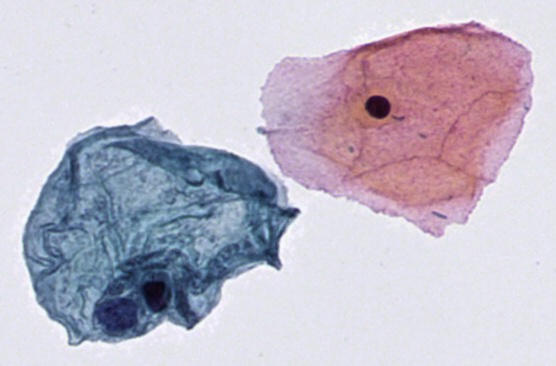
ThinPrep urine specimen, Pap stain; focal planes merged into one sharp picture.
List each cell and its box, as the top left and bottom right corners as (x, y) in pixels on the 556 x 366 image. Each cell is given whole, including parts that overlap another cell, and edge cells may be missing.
1. Superficial squamous epithelial cell: (260, 21), (534, 237)
2. Superficial squamous epithelial cell: (22, 121), (300, 345)
3. Urothelial cell: (91, 249), (189, 340)
Cells identified: 2 superficial squamous cells and 1 urothelial cell.